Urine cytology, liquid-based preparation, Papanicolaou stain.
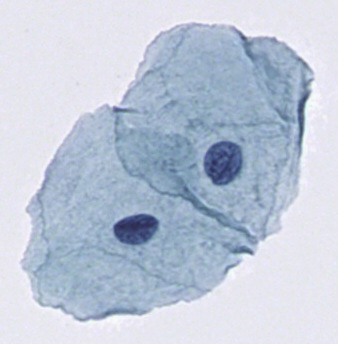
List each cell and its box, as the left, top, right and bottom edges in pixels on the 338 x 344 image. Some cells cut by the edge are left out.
1. Superficial squamous cell: left=115, top=24, right=315, bottom=243
2. Superficial squamous cell: left=21, top=106, right=259, bottom=322
Cells identified: 2 superficial squamous cells.